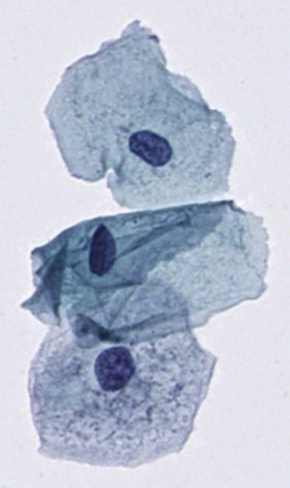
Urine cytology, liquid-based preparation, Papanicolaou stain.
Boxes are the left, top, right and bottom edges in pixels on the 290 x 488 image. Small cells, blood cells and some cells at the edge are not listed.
Superficial squamous cells: left=45, top=22, right=235, bottom=255; left=25, top=200, right=269, bottom=345; left=28, top=282, right=217, bottom=468
3 superficial squamous cells.